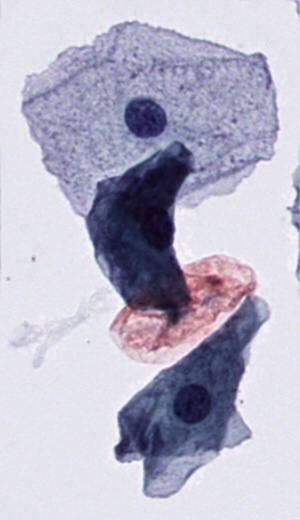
Touching or overlapping cells in a urine cytology slide.
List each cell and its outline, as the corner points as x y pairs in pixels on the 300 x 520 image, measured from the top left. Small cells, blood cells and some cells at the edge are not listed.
Superficial squamous cell at [265 55 260 52 242 54 222 44 186 38 178 32 141 22 122 22 100 34 88 46 73 46 66 49 46 70 30 75 24 82 22 113 28 121 32 138 38 142 45 168 57 178 64 196 70 200 76 214 87 217 90 214 101 214 131 224 148 224 171 214 175 203 184 208 196 208 209 198 234 192 240 182 251 175 257 163 274 156 280 126 276 107 276 86]
Superficial squamous cell at [179 144 164 148 154 158 142 162 122 176 103 181 99 186 96 201 86 215 86 227 94 242 97 264 124 300 133 307 147 310 180 310 186 302 186 284 174 253 174 204 178 188 189 173 192 162 188 152]
Superficial squamous cell at [256 272 240 260 234 260 225 254 198 258 183 266 176 262 165 264 129 292 125 306 120 308 108 326 110 337 125 356 148 366 163 365 216 330 219 325 223 325 222 328 208 341 232 329 241 328 241 338 249 345 255 332 270 316 267 304 256 294]
Superficial squamous cell at [256 287 222 328 206 338 179 363 156 374 149 385 136 393 119 413 120 440 116 456 121 462 143 458 142 490 147 497 167 498 174 495 193 473 212 462 222 448 232 448 252 438 251 430 235 412 234 400 249 362 250 345 256 332 270 317 267 304 256 295]
In this view: 4 superficial squamous cells.